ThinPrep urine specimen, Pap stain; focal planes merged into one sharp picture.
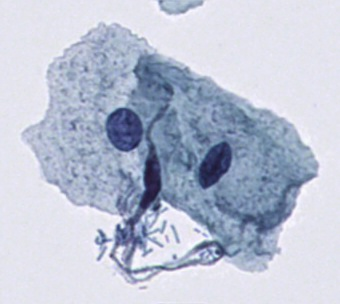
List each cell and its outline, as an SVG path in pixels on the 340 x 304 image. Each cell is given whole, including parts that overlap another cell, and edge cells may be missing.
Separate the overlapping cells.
In this view: 2 superficial squamous cells.
1. Superficial squamous cell: d="M100 24L48 66L46 116L23 131L21 138L36 154L44 179L57 186L72 203L98 208L133 220L157 204L169 172L175 168H182L186 159L180 118L172 107L174 83L170 74L171 60L154 52L144 38L132 34L125 27L118 24Z"
2. Superficial squamous cell: d="M154 52L138 64L140 101L148 113V136L153 152L148 167V183L168 204L186 212L208 230L222 247L226 257L245 272L260 274L267 269L278 252L280 228L294 212L300 188L318 172L316 158L288 120L269 110L252 106L248 100L222 90L211 78Z"